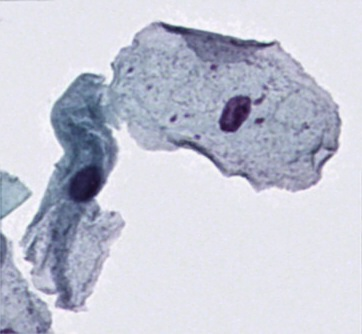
Papanicolaou-stained urine cytology from a healthy person.
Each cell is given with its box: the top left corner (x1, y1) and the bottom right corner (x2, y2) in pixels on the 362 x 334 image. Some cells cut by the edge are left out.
- x1=111, y1=21, x2=341, y2=191: superficial squamous epithelial cell
- x1=21, y1=73, x2=123, y2=311: superficial squamous epithelial cell
2 superficial squamous cells.